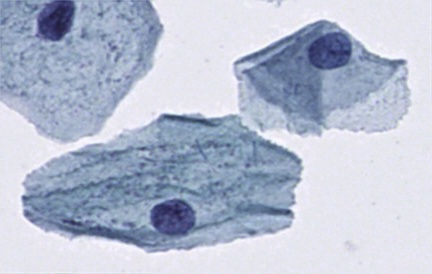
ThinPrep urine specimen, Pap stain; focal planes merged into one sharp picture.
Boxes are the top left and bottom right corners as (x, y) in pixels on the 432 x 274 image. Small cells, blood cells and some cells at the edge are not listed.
Superficial squamous epithelial cell at (232, 21), (412, 137)
Superficial squamous epithelial cell at (22, 113), (304, 253)
Cells identified: 2 superficial squamous cells.